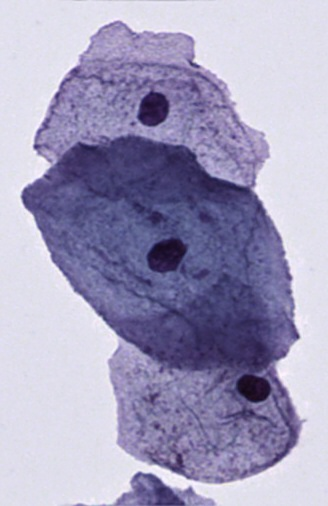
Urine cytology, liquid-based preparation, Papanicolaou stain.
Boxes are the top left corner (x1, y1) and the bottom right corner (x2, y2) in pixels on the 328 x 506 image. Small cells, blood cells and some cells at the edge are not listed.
Superficial squamous cells: x1=34, y1=21, x2=270, y2=233; x1=22, y1=135, x2=299, y2=371; x1=108, y1=281, x2=302, y2=483
3 superficial squamous cells.